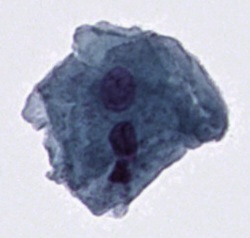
ThinPrep urine specimen, Pap stain; focal planes merged into one sharp picture.
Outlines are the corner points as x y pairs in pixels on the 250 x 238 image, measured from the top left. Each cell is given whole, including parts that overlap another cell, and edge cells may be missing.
1. Superficial squamous epithelial cell: [75 29 73 49 81 71 73 87 73 99 80 110 81 136 90 157 121 157 164 141 179 141 193 149 207 142 219 141 226 133 229 115 222 95 198 59 187 53 179 41 143 31 138 27 122 28 107 21 80 25]
2. Superficial squamous epithelial cell: [143 35 117 43 104 54 67 55 37 82 21 111 21 118 31 129 44 123 47 125 42 143 50 155 47 167 49 180 75 194 97 216 103 215 110 208 116 217 126 213 133 198 164 169 182 158 190 146 188 125 182 113 165 94 167 68 150 41]
In this view: 2 superficial squamous cells.